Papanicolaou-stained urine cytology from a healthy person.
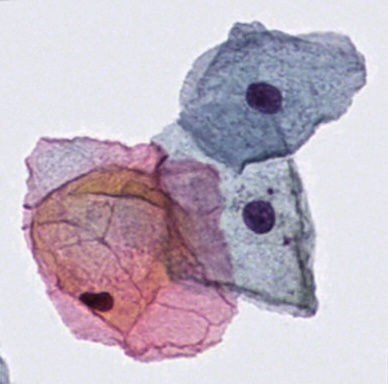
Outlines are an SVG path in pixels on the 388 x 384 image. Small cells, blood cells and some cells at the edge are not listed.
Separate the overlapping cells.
Cells identified: 3 superficial squamous cells.
- d="M351 39L340 32H308L292 36L280 30H268L262 22L234 24L226 42L194 60L180 90L182 110L178 121L199 153L227 168H243L248 164L294 154L311 139L318 127L342 116L349 108L354 94L366 82V60L356 50Z": superficial squamous epithelial cell
- d="M187 106L180 112L178 119L164 128L154 140L162 151V160L154 171V187L162 215L152 249L167 275L176 284L188 288H204L233 298H244L269 312L295 318L314 316L318 311L314 276L316 226L300 172L279 128L272 119L241 98Z": superficial squamous epithelial cell
- d="M42 139L40 143L47 146L44 152L46 160L60 166L63 173L50 186L29 188L22 204V228L36 268L45 283L46 294L62 322L77 339L118 346L128 357L145 364L172 358H192L218 345L228 325L238 315L240 294L234 277L230 244L218 222L220 202L215 190L200 182L193 186L186 197L178 196L172 187V180L181 175L182 169L157 142L124 146L120 142H103L86 136L69 140Z": superficial squamous epithelial cell